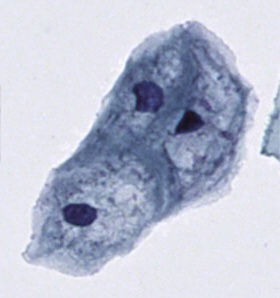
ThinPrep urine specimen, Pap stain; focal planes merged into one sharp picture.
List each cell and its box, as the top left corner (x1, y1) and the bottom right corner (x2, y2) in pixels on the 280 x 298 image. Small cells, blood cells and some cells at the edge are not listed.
- x1=59, y1=23, x2=199, y2=172: superficial squamous cell
- x1=131, y1=23, x2=259, y2=224: superficial squamous cell
- x1=22, y1=123, x2=179, y2=277: superficial squamous cell
In this view: 3 superficial squamous cells.